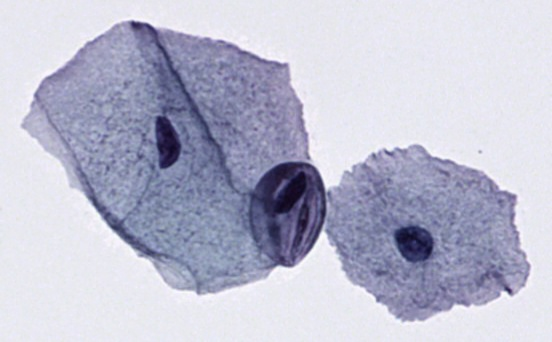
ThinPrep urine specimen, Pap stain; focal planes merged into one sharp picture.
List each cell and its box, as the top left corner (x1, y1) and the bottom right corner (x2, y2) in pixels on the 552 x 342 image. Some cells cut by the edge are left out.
Superficial squamous epithelial cell at x1=22, y1=21, x2=312, y2=295
Superficial squamous epithelial cell at x1=248, y1=161, x2=326, y2=267
Superficial squamous epithelial cell at x1=323, y1=145, x2=530, y2=321
3 superficial squamous cells.